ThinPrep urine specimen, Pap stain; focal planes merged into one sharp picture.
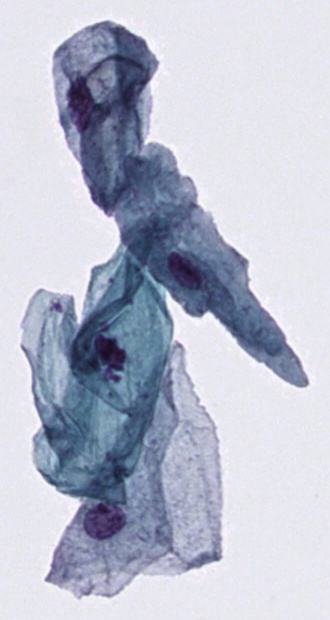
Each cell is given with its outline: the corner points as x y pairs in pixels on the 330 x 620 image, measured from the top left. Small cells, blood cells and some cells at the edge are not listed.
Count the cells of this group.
4 superficial squamous cells.
Superficial squamous epithelial cell at [103 20 79 31 58 47 53 55 53 82 59 121 73 156 80 162 91 198 102 211 115 216 139 186 135 162 149 133 153 108 149 84 159 64 141 38 117 22]
Superficial squamous epithelial cell at [127 158 123 164 123 200 117 212 123 244 191 316 200 318 205 314 213 315 256 360 269 366 291 385 301 388 307 386 309 382 300 359 289 348 276 322 263 310 251 292 246 258 224 241 213 218 197 204 193 182 183 177 184 192 177 198 170 198 164 194 161 188 164 171 161 157 164 147 159 144 150 144 141 153]
Superficial squamous epithelial cell at [126 248 117 252 117 262 111 280 97 299 86 308 85 318 81 324 77 323 72 298 62 294 55 304 31 303 23 319 21 347 33 366 33 399 43 422 33 437 33 461 37 470 59 492 73 498 95 498 109 502 119 500 126 478 144 456 149 433 159 416 167 373 167 351 173 343 175 328 164 292 152 281 140 261]
Superficial squamous epithelial cell at [178 342 171 346 169 359 158 378 137 396 109 454 86 478 82 490 83 500 78 512 56 546 47 580 55 586 67 589 78 598 114 596 141 574 176 576 181 572 217 562 223 554 223 472 217 428 198 399 187 371 187 352]